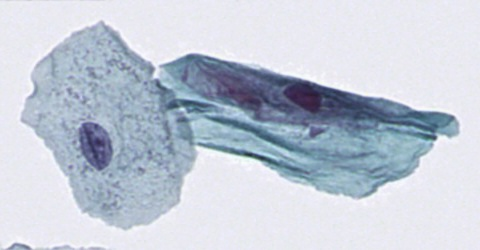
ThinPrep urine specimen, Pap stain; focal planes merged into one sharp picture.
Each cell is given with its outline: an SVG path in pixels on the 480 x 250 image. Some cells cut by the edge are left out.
- d="M155 78L163 107L178 118L182 133L194 145L228 155L248 157L268 166L288 181L354 199H363L384 184L408 176L438 139L456 137L460 131L458 120L448 113L418 111L404 107L396 101L362 97L318 83L272 73L267 69L248 67L198 53L184 55L164 64L158 69Z": superficial squamous epithelial cell
- d="M100 21L70 35L35 66L32 71L34 91L24 104L21 119L52 149L57 163L70 181L74 199L82 211L118 229H131L154 221L176 205L180 199L184 177L195 165L196 147L192 128L180 109L177 97L155 79L154 69L148 61L133 52L111 26Z": superficial squamous epithelial cell
2 superficial squamous cells.